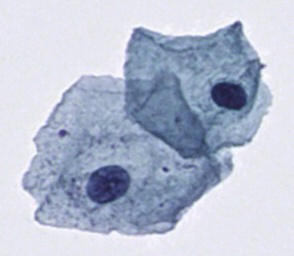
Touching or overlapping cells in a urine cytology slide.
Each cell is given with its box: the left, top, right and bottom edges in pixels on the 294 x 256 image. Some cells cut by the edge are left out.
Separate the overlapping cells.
In this view: 2 superficial squamous cells.
- left=123, top=22, right=273, bottom=158: superficial squamous cell
- left=21, top=74, right=235, bottom=236: superficial squamous cell